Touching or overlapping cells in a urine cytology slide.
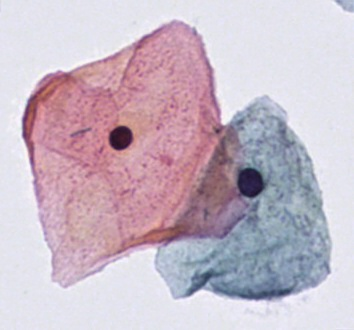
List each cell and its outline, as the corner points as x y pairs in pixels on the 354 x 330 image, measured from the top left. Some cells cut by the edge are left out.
- [183 21 167 21 131 46 105 59 91 61 73 71 55 71 45 75 27 100 21 119 21 136 26 143 33 173 33 189 45 241 51 250 51 276 57 285 71 287 73 283 101 271 111 261 138 249 163 246 184 237 225 235 239 219 243 201 235 181 237 141 233 131 221 120 215 73 205 45 196 30]: superficial squamous epithelial cell
- [271 97 257 98 240 110 231 123 224 127 219 135 215 153 188 197 174 228 157 243 156 269 177 299 185 299 205 289 229 299 280 301 318 286 331 273 331 236 323 211 323 195 315 179 311 157 298 136 291 131 286 113]: superficial squamous epithelial cell
2 superficial squamous cells.